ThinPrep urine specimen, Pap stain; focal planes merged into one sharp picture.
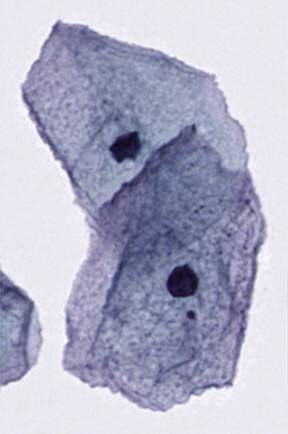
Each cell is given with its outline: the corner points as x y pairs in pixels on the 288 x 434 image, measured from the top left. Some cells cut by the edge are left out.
Superficial squamous cell at [60 21 43 45 39 58 22 84 22 99 38 133 66 170 74 197 88 216 88 223 94 230 143 247 187 247 198 243 245 198 252 188 246 169 246 137 240 123 228 115 226 101 216 77 154 49 124 43 83 25]
Superficial squamous cell at [193 135 180 137 158 150 136 179 120 189 110 203 89 216 88 222 92 232 88 254 74 279 64 314 66 347 62 354 63 368 70 375 92 387 112 389 136 406 151 411 166 411 210 389 226 389 234 384 238 357 250 320 250 307 258 272 258 251 268 236 266 217 250 173 242 167 226 164 216 150]
In this view: 2 superficial squamous cells.